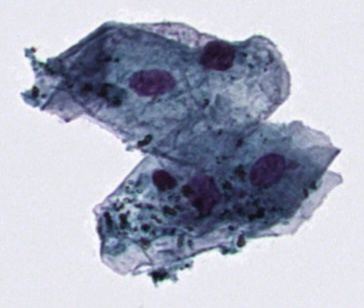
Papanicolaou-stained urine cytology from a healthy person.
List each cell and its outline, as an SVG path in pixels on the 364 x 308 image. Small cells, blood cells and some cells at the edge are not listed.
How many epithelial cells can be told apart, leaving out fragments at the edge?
In this view: 3 superficial squamous cells.
- d="M36 64V86L42 94V110L64 121L86 116L122 140L128 148L174 158L194 166H218L234 162L243 150L244 142L251 131L272 116L289 96L292 86L290 72L282 60V54L268 37L256 34L240 42H230L214 35L202 34L188 24L108 22L56 58Z": superficial squamous epithelial cell
- d="M322 132H316L301 122H264L240 128H224L206 134L195 144L192 153L183 156V159L218 174L224 194L226 215L240 224L250 238L283 236L304 224L316 212L329 190L342 182L339 173L328 171L329 165L338 156V149Z": superficial squamous epithelial cell
- d="M246 131L212 132L189 149L170 154H152L138 163L109 197L94 206L96 231L100 236V257L106 266L120 276H133L148 266L184 268L195 255L216 247H222L223 250L227 248L231 254L240 252L248 242L244 228L254 210V204L238 171L239 159L246 143Z": superficial squamous epithelial cell